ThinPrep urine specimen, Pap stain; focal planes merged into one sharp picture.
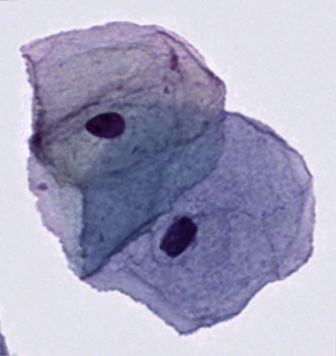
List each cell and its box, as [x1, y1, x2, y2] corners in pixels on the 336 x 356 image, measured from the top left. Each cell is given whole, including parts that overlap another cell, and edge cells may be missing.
Superficial squamous cell at [20, 22, 226, 257]
Superficial squamous cell at [72, 112, 316, 334]
2 superficial squamous cells.